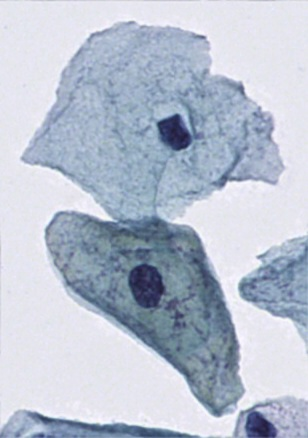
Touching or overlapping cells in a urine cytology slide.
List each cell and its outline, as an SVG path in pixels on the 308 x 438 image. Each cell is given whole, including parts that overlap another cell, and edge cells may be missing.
1. Superficial squamous epithelial cell: d="M22 155V161L26 164L56 170L83 188L114 220L147 235L183 216L190 205L206 199L232 181L277 183L284 171V164L272 138L274 117L257 106L246 95L241 84L210 71V45L205 37L174 27L140 25L131 21L118 22L104 31L92 34L79 48L60 77L55 106Z"
2. Superficial squamous epithelial cell: d="M53 216L48 223L44 239L50 263L67 294L80 307L106 317L118 329L160 353L186 377L193 394L216 417H228L234 413L244 393V384L240 377V345L226 295L198 233L187 225L168 223L156 217L133 223H110L77 211H61Z"
Cells identified: 2 superficial squamous cells.